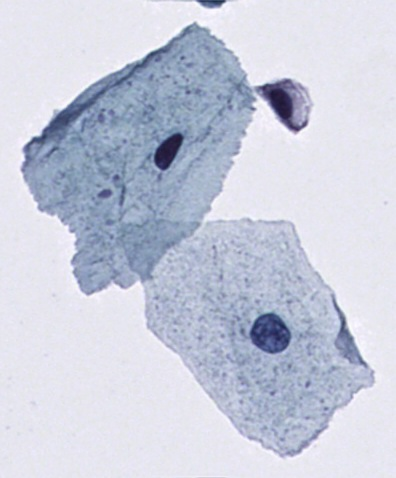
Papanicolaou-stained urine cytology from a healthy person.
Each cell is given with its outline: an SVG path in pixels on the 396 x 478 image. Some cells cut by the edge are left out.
Urothelial cell at d="M258 87V97L274 111L285 128L293 133H300L308 125L312 101L304 86L292 79H280Z"
Superficial squamous cell at d="M200 25L186 27L173 40L140 61L89 86L55 115L39 137L26 144L22 163L24 181L40 211L58 217L73 233L76 239V255L72 260V271L81 291L87 295H94L112 283L122 287L132 286L153 270L165 252L192 235L202 225L212 202L222 191L234 156L242 146V139L256 110V93L249 85L238 57L218 37Z"
Superficial squamous cell at d="M128 230L122 241L131 265L142 279L144 315L148 328L166 347L181 356L212 401L228 415L236 429L250 440L282 457H294L304 451L326 429L332 416L346 407L357 392L373 386L376 377L356 347L346 317L336 302V296L313 269L302 250L298 233L290 222L284 219L207 221L192 227L176 221L158 219Z"
2 superficial squamous cells and 1 urothelial cell.